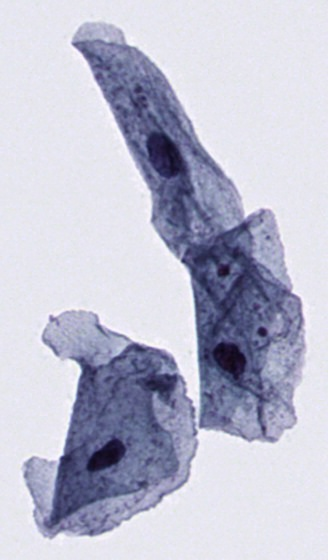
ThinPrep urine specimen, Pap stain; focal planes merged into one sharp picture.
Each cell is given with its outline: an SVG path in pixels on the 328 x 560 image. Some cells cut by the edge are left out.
1. Superficial squamous cell: d="M85 23L72 36V43L90 64L98 86L126 139L131 156L150 189V218L155 230L170 252L181 259L191 272L235 257L248 244L242 198L220 166L198 142L195 128L178 102L174 90L162 72L140 50L125 43L119 29L104 22Z"
2. Superficial squamous cell: d="M262 208L252 213L236 229L197 247L186 264L192 276L196 302V344L200 374L199 426L205 430H218L240 436L251 442H276L296 422L294 394L302 379L308 348L302 303L291 291L276 218L270 210Z"
3. Superficial squamous cell: d="M70 310L57 315L48 322L42 332L43 342L54 354L78 362L84 370L61 459L54 463L34 456L22 467L34 500L36 525L47 538H54L62 532L74 536L104 534L135 514L150 510L187 481L193 456L198 449L194 406L188 394L187 382L172 354L166 350L134 343L124 335L104 327L94 312Z"
3 superficial squamous cells.